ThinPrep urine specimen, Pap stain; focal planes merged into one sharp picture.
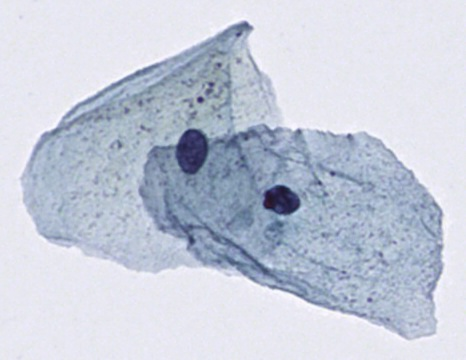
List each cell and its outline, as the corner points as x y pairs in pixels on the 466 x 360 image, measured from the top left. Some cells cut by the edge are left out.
1. Superficial squamous epithelial cell: [249 22 240 21 175 57 147 66 107 86 105 90 73 107 55 129 39 138 21 176 21 187 27 210 41 236 57 246 75 246 93 258 113 260 131 270 162 272 187 264 204 264 213 246 233 238 254 217 273 178 277 162 277 134 281 130 283 116 277 104 275 89 252 60 247 44 253 30]
2. Superficial squamous epithelial cell: [149 156 141 174 143 206 158 227 187 243 195 264 209 266 225 274 241 275 265 287 295 294 311 304 359 316 409 340 425 338 436 332 437 318 433 292 443 270 443 212 413 173 371 134 333 134 323 130 292 130 283 126 257 124 227 136 205 136 200 132 189 132 179 142 163 146]
In this view: 2 superficial squamous cells.